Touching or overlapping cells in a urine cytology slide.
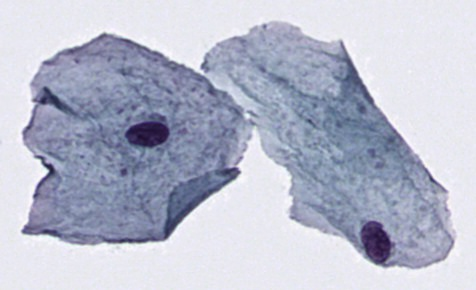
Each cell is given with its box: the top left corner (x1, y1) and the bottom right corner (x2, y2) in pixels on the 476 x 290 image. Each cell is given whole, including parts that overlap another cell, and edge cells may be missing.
Superficial squamous cells: x1=22, y1=33, x2=252, y2=245; x1=202, y1=21, x2=456, y2=269
2 superficial squamous cells.